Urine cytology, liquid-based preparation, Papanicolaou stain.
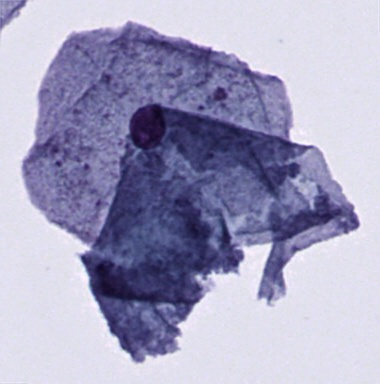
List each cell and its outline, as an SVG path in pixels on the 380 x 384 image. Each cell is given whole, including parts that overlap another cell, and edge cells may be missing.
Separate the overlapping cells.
2 superficial squamous cells.
Superficial squamous epithelial cell at d="M72 32L47 68L40 84L36 142L24 158L22 178L28 197L47 220L96 248H108L117 244L152 218L168 221L194 245L202 244L207 229H212L218 234L221 242L219 252L209 264V269L214 272L232 268L236 262L237 251L242 246L273 241L280 225L275 211L276 203L295 177L302 152L301 145L293 144L288 140L292 129V109L284 82L272 74H263L247 67L238 57L228 52L198 46L183 38L163 36L136 22H127L120 28Z"
Superficial squamous epithelial cell at d="M130 132L126 136L123 164L112 202L98 237L85 251L83 267L111 333L133 361L143 365L159 361L183 348L185 323L195 304L206 292L242 265L244 247L231 219L219 213L190 180L175 156L155 138L139 132Z"